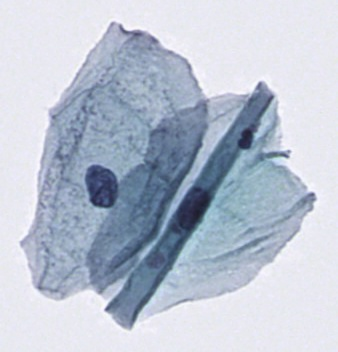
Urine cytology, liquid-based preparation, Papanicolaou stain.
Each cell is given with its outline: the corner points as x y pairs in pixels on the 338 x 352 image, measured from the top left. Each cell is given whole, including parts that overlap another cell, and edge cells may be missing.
1. Superficial squamous cell: [118 22 110 24 99 44 88 54 72 85 49 112 49 126 37 182 35 218 21 241 21 248 28 258 33 286 42 295 53 300 66 300 88 288 107 298 117 292 137 266 141 254 161 234 175 204 175 198 195 168 207 140 209 110 191 64 164 48 149 32 125 30]
2. Superficial squamous cell: [265 85 256 87 249 96 224 94 209 98 198 106 180 110 151 130 147 141 145 165 121 186 119 204 112 212 106 233 95 250 91 264 95 286 110 273 116 262 115 257 106 250 106 243 117 241 123 248 131 248 128 234 139 216 174 194 191 173 192 177 181 194 181 200 166 221 163 232 131 270 123 288 107 303 106 312 122 329 131 330 135 328 140 317 165 311 175 304 227 294 252 281 260 269 272 261 297 234 300 224 314 206 314 194 287 166 289 152 281 140 277 102 273 92]
3. Superficial squamous cell: [259 80 247 96 236 119 208 156 160 237 111 300 104 315 110 316 120 328 133 331 138 317 161 286 186 242 195 233 203 214 210 208 216 191 274 99 274 94]
Cells identified: 3 superficial squamous cells.